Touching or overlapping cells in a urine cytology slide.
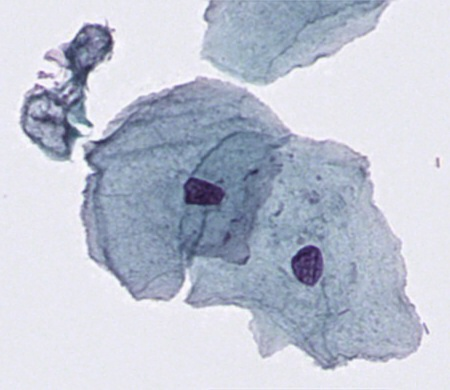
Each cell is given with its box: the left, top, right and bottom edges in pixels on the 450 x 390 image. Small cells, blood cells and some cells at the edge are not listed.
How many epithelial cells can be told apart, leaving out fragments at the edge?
2 superficial squamous cells.
Superficial squamous cell at left=79, top=77, right=289, bottom=301
Superficial squamous cell at left=177, top=133, right=423, bottom=369